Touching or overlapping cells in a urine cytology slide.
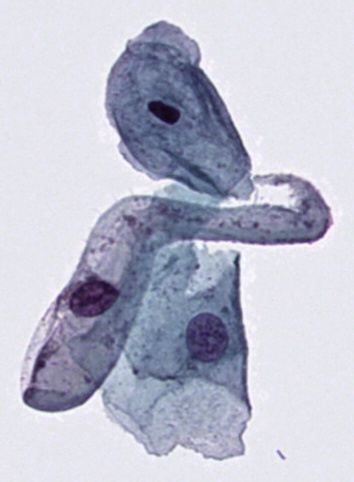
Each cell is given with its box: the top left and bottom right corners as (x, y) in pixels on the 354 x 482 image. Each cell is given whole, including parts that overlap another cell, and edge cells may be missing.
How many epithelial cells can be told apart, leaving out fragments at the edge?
In this view: 3 superficial squamous cells.
Superficial squamous cell at (105, 21), (251, 203)
Superficial squamous cell at (21, 195), (177, 413)
Superficial squamous cell at (71, 200), (251, 461)